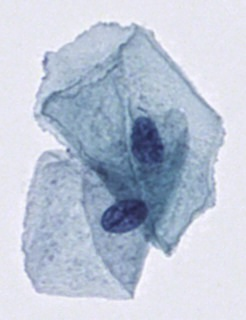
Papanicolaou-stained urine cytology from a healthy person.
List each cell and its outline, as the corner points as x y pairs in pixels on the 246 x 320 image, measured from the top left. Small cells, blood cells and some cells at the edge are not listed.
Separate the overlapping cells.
2 superficial squamous cells.
- [104 22 82 33 69 46 46 54 43 60 45 76 37 94 34 118 41 128 55 136 83 166 95 174 124 213 146 226 151 244 159 252 171 256 187 226 215 205 215 162 225 139 225 128 219 114 201 98 189 78 167 56 151 31 139 24 120 26]: superficial squamous cell
- [46 151 39 156 23 218 23 266 31 284 37 292 71 298 131 300 143 272 145 258 151 250 153 236 167 211 171 183 168 180 149 178 128 150 99 156 64 150]: superficial squamous cell